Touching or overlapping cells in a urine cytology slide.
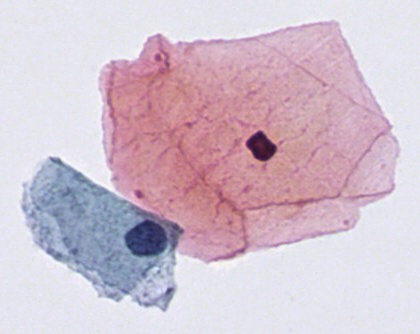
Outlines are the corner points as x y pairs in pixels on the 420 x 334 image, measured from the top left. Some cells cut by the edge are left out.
1. Superficial squamous epithelial cell: [336 22 308 23 234 41 172 43 162 35 153 35 133 61 118 59 102 67 100 123 102 145 112 185 118 194 160 221 177 252 208 263 217 263 240 257 250 251 261 251 339 233 357 224 361 208 386 198 396 187 394 171 400 155 399 143 363 79 354 55]
2. Superficial squamous epithelial cell: [48 157 26 186 22 199 28 229 37 244 56 261 91 281 100 297 112 301 130 297 142 306 166 311 176 295 174 267 182 236 177 226 100 187 86 175 66 165 62 159]
Cells identified: 2 superficial squamous cells.